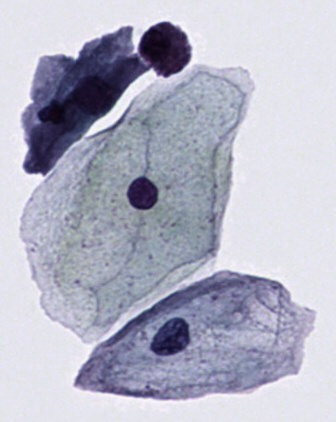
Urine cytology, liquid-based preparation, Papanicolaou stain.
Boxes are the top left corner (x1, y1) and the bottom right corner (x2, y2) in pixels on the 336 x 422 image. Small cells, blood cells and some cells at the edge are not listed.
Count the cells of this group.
3 superficial squamous cells and 1 urothelial cell.
Urothelial cell: x1=138, y1=23, x2=192, y2=77
Superficial squamous cells: x1=22, y1=27, x2=150, y2=175; x1=20, y1=65, x2=254, y2=343; x1=74, y1=271, x2=316, y2=401